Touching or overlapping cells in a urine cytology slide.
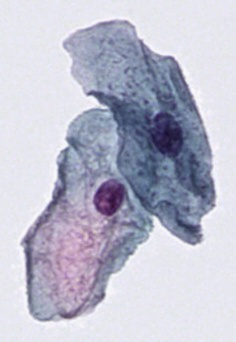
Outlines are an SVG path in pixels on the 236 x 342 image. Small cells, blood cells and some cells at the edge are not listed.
- d="M66 37L64 43L65 49L72 56V77L88 96L102 103L112 113L118 127L116 163L120 175L126 179L144 207L167 230L187 243L198 241L201 218L216 205L212 151L202 117L178 61L169 55L152 51L140 39L133 25L124 19L104 21Z": superficial squamous cell
- d="M134 111L93 107L74 118L66 131L68 145L56 157L58 177L50 203L38 215L20 243L26 257V303L29 313L38 321L74 319L92 313L106 293L108 279L124 266L130 255L152 233L154 214L150 203L156 186L158 157L148 121Z": superficial squamous cell
In this view: 2 superficial squamous cells.